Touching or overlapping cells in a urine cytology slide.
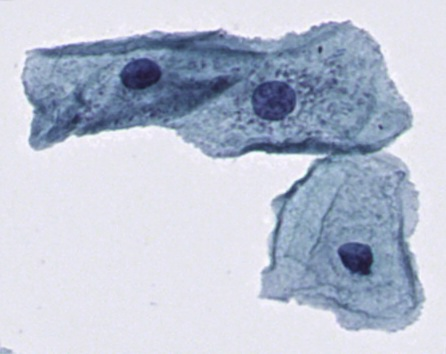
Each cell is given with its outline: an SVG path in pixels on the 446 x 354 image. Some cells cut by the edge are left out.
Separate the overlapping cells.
In this view: 3 superficial squamous cells.
Superficial squamous epithelial cell at d="M303 36L287 34L277 41L247 39L221 29L187 33L149 31L119 39L83 41L61 47L31 49L25 57V67L21 73L25 95L33 106L29 143L37 149H49L65 138L75 135H91L141 125H161L177 129L183 120L211 107L242 83L257 59L283 45L292 46Z"
Superficial squamous epithelial cell at d="M413 112L390 79L378 43L371 35L349 21L322 23L303 35L288 33L281 39H247L220 29L193 33L190 37L187 61L177 68L157 98L159 125L173 127L187 143L199 147L210 157L221 159L237 157L251 151L366 155L387 148L413 124Z"
Superficial squamous epithelial cell at d="M338 147L317 158L305 175L273 199L271 207L277 222L267 241L269 265L263 269L261 275V297L271 301H293L305 307L333 311L339 325L347 331L375 329L394 333L419 319L425 301L423 285L417 273V261L409 247V239L419 221V194L411 183L409 169L393 154L387 151H364L357 147Z"